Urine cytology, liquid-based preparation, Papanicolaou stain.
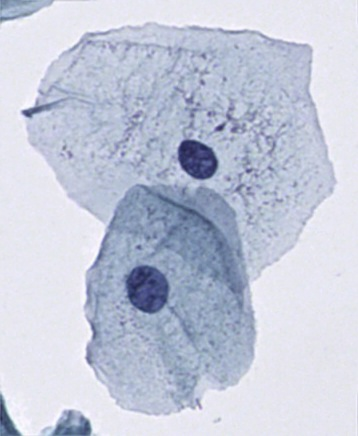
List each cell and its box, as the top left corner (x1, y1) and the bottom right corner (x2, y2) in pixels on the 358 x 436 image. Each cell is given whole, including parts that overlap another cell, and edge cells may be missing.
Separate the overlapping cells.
Cells identified: 2 superficial squamous cells.
- x1=25, y1=22, x2=335, y2=288: superficial squamous cell
- x1=85, y1=184, x2=257, y2=416: superficial squamous cell